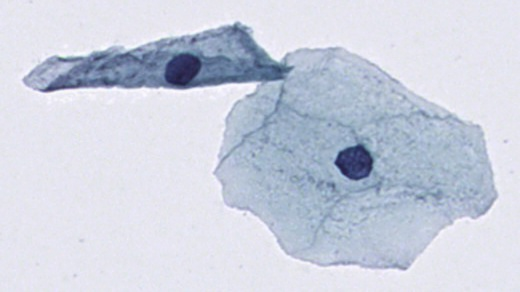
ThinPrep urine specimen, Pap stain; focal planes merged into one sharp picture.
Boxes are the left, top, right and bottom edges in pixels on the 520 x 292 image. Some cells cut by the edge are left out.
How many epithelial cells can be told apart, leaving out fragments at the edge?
Cells identified: 2 superficial squamous cells.
- left=24, top=24, right=286, bottom=92: superficial squamous epithelial cell
- left=214, top=46, right=496, bottom=270: superficial squamous epithelial cell